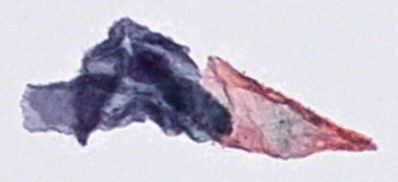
ThinPrep urine specimen, Pap stain; focal planes merged into one sharp picture.
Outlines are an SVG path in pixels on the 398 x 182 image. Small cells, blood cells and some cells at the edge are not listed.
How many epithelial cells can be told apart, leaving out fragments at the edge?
Cells identified: 3 superficial squamous cells.
1. Superficial squamous epithelial cell: d="M83 59V73L93 82L111 91L147 102L179 104L192 98L203 84V75L197 60L187 49L169 41L163 34L130 19L118 20L104 39L91 46Z"
2. Superficial squamous epithelial cell: d="M131 74L127 83L129 94L150 122L170 137L184 136L191 143L200 146L222 145L235 131L236 118L222 109L212 94L188 73L160 64H150L136 69Z"
3. Superficial squamous epithelial cell: d="M152 91L145 83L107 74H90L65 80L25 84L26 105L21 116L22 126L26 134L60 135L79 142L85 148L93 131L109 132L127 124L144 122L151 107Z"